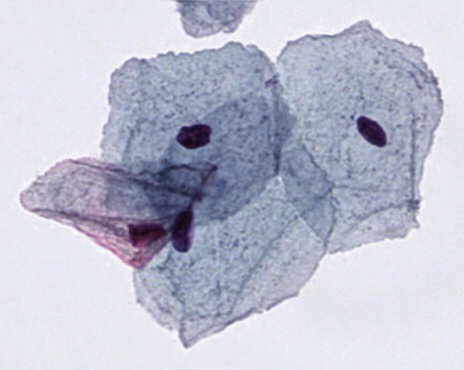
Touching or overlapping cells in a urine cytology slide.
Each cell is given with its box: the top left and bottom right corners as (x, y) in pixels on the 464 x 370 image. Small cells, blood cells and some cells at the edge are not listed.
Superficial squamous cells: (100, 41), (296, 221); (266, 21), (444, 253); (19, 160), (229, 270); (132, 76), (335, 348)
In this view: 4 superficial squamous cells.